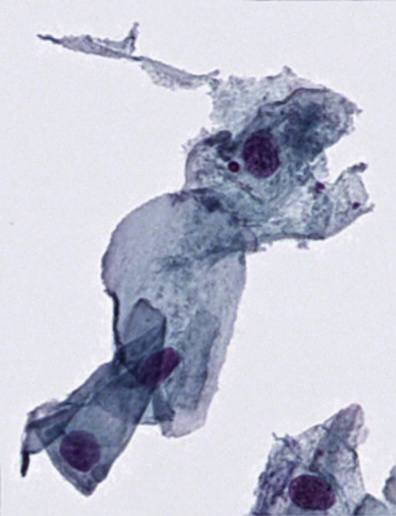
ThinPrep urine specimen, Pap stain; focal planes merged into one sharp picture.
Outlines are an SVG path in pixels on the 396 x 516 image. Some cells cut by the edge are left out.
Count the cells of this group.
4 superficial squamous cells.
- d="M348 100L322 86L304 82L291 72L258 80L257 88L262 101L234 136L224 128L214 130L205 148L189 155L186 161V192L201 208L228 216L240 228H262L285 217L314 188L326 186L328 167L322 154L324 145L317 132L325 128L340 136L351 126L355 110Z": superficial squamous epithelial cell
- d="M210 190L185 189L164 194L142 205L116 227L102 256V285L114 302L112 329L116 360L108 372L96 378L99 400L107 409L132 422H153L163 435L170 438L188 435L206 421L208 406L218 388V376L226 360L239 300L246 285L244 255L256 248L254 240L231 212L224 198Z": superficial squamous epithelial cell
- d="M156 303L138 293L111 333L104 364L55 403L28 404L20 437L21 476H24L30 452L33 448L41 446L53 456L77 494L86 498L97 488L141 423L155 391L168 331Z": superficial squamous epithelial cell
- d="M362 408L357 404L350 405L324 423L312 426L298 436L278 438L270 448L266 466L258 478L252 504L253 514L353 515L386 514L392 511L389 505L366 492L358 459V448L368 438Z": superficial squamous epithelial cell